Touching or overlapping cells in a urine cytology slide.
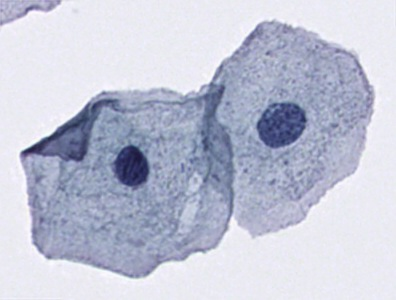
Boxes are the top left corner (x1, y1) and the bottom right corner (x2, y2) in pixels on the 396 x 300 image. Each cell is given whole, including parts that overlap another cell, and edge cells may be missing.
Superficial squamous cells: x1=200, y1=20, x2=376, y2=236; x1=20, y1=84, x2=234, y2=278
Cells identified: 2 superficial squamous cells.